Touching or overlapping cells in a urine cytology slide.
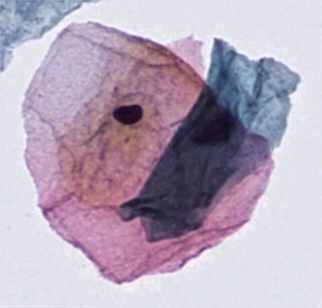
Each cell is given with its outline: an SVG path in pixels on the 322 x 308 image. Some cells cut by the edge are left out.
Superficial squamous epithelial cell at d="M297 74L272 58L249 60L224 40L216 41L213 44L207 85L176 130L173 140L169 142L166 152L143 189L132 202L121 208V215L129 220L139 221L152 240L177 238L201 228L213 210L243 180L271 166V154L285 134L291 110V94L301 80Z"
Superficial squamous epithelial cell at d="M76 22L65 27L51 42L23 96L21 134L26 150L27 172L38 206L63 247L81 254L102 278L114 285L156 281L181 269L259 220L250 224L253 213L269 187L275 168V152L262 137L236 119L195 69L180 57L152 47L147 41L120 26L107 22Z"
Cells identified: 2 superficial squamous cells.